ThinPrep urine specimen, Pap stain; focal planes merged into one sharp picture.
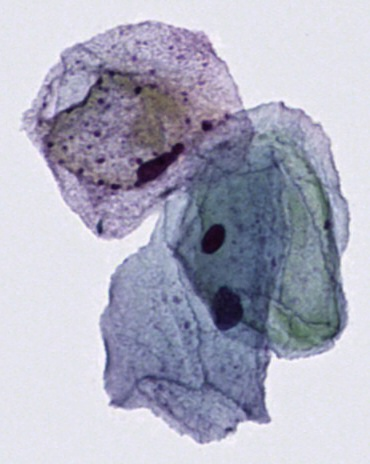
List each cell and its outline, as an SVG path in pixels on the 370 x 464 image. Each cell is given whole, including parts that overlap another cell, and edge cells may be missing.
1. Superficial squamous cell: d="M200 31L175 28L161 22H141L110 29L61 52L58 63L45 76L43 86L35 96V102L21 118L25 134L51 168L59 192L68 206L97 236L105 240L126 237L144 219L165 206L171 197L179 193L193 197V191L198 184L238 172L245 164L253 136L251 122L226 64L217 56L208 37Z"
2. Superficial squamous cell: d="M271 102L251 110H241L223 122L218 136L195 164L185 207L174 219L162 222L158 237L172 254L179 276L186 287L206 304L221 331L243 332L274 355L285 360H298L330 351L349 322V305L341 280V258L349 242V206L339 186L331 142L326 131L298 108H291L283 102Z"
3. Superficial squamous cell: d="M260 133L237 135L216 145L185 182L173 191L165 201L148 239L120 263L112 278L107 306L102 314V338L106 360L104 387L112 405L118 409L146 408L177 435L198 446L212 445L234 436L238 426L247 420H257L263 426L270 424L265 400V380L272 359L268 317L273 292L285 264L290 227L283 201L286 159L276 143Z"
In this view: 3 superficial squamous cells.